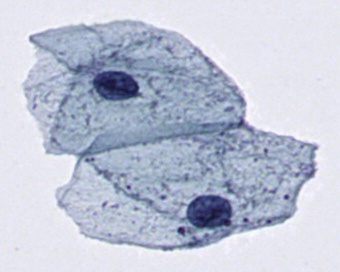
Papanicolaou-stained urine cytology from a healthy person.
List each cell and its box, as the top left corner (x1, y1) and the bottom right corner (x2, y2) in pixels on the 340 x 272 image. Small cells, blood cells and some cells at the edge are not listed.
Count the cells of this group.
In this view: 2 superficial squamous cells.
- x1=23, y1=20, x2=246, y2=156: superficial squamous cell
- x1=56, y1=120, x2=318, y2=250: superficial squamous cell